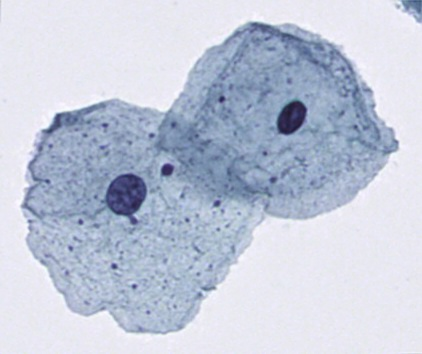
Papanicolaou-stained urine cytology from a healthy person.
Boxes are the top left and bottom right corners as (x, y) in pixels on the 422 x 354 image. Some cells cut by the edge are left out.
Superficial squamous cells: (159, 21), (399, 219); (21, 99), (267, 333)
Cells identified: 2 superficial squamous cells.